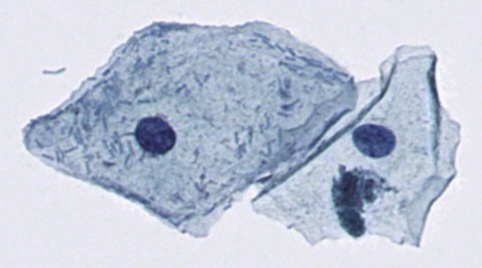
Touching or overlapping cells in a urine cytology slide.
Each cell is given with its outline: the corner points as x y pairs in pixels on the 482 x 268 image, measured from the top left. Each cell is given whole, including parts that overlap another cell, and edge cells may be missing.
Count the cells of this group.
Cells identified: 2 superficial squamous cells.
1. Superficial squamous epithelial cell: [359 93 357 85 345 68 313 46 297 40 288 31 257 20 239 26 154 22 137 31 125 44 115 49 108 62 55 110 25 126 23 144 31 154 55 170 128 198 181 233 205 238 214 223 243 196 251 184 257 184 258 188 268 188 305 165 337 126 358 108]
2. Superficial squamous epithelial cell: [430 46 405 45 395 48 393 54 380 65 378 78 361 84 350 81 334 98 322 102 304 123 284 127 281 130 279 145 270 157 268 180 253 199 255 208 298 233 314 249 322 241 357 240 364 235 419 247 425 234 430 207 456 177 457 149 461 143 461 124 447 112 436 93 434 70 437 59]